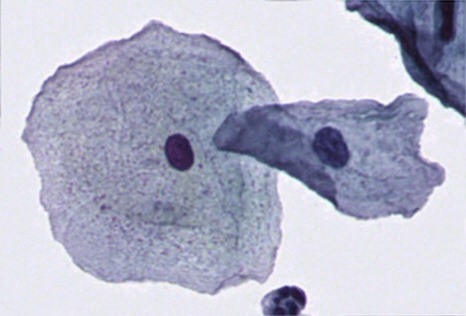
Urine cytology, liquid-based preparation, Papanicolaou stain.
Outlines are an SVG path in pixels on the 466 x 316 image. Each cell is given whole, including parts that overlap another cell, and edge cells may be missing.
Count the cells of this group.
Cells identified: 2 superficial squamous cells.
Superficial squamous cell at d="M45 81L27 116L22 138L33 154L41 176L39 200L49 213L51 233L63 244L79 268L97 279L113 284L169 282L202 294H217L245 282L269 280L281 243L283 206L277 192L275 171L281 155L279 140L283 129V112L272 86L263 74L248 65L233 48L211 36L182 34L167 24L151 20L130 38L107 42L85 54L80 60L61 66Z"
Superficial squamous cell at d="M445 179L441 166L437 162L427 160L421 153V136L429 104L415 94H404L387 106L370 98L253 106L229 116L221 124L215 137L219 148L248 156L273 170L293 176L329 200L341 213L359 220H376L387 216L410 218L422 209L433 190Z"